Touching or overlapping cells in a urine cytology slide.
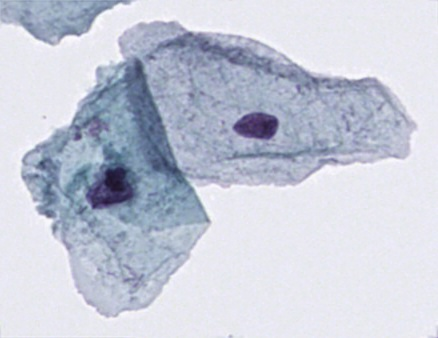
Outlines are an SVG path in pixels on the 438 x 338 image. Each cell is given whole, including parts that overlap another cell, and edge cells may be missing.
1. Superficial squamous epithelial cell: d="M119 39V51L125 59V91L142 153L157 170L175 171L197 187L295 185L325 165L375 163L391 157L405 159L411 151L409 140L415 123L405 113L400 100L377 78L347 79L309 73L264 43L225 33L189 31L176 21L137 23L127 29Z"
2. Superficial squamous epithelial cell: d="M142 77L127 83L129 97L140 98L146 105L133 123V146L130 150L119 151L111 146V122L106 114L96 109L66 127L53 131L45 141L27 152L21 162V175L32 195L37 213L53 221V237L65 245L69 253L76 288L84 300L103 317H115L124 311L143 309L154 302L211 225L208 213L195 190L173 161L161 121Z"
2 superficial squamous cells.